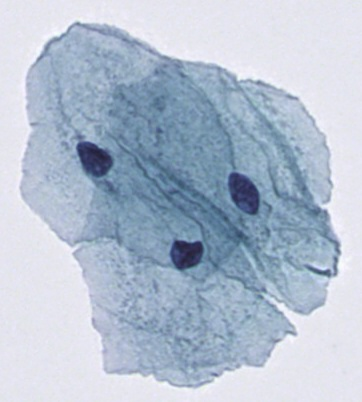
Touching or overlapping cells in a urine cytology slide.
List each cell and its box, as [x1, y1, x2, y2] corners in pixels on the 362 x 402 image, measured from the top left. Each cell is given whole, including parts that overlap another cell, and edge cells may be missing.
Superficial squamous cell at [20, 23, 243, 283]
Superficial squamous cell at [87, 59, 340, 314]
Superficial squamous cell at [73, 165, 295, 387]
In this view: 3 superficial squamous cells.